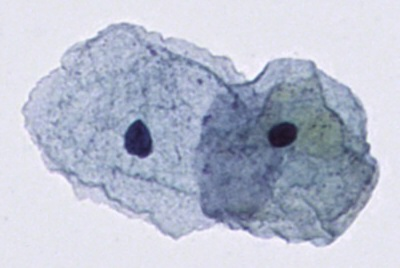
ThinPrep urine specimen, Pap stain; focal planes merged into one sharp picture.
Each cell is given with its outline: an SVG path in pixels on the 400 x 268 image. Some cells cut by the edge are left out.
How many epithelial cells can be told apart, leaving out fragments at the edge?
2 superficial squamous cells.
Superficial squamous epithelial cell at d="M30 92L22 116L28 134L39 147L47 169L65 176L71 183L76 197L86 202L110 205L118 213L154 224L170 238H182L191 232L205 230L216 222H224L254 209L269 192L270 184L282 162V150L274 135V121L268 104L256 86L244 80L229 57L216 56L180 38H164L131 22L111 24L89 40L79 42L65 51L60 68L43 77Z"
Superficial squamous epithelial cell at d="M276 58L264 66L262 74L254 81L228 89L219 95L209 108L202 128L201 146L194 160L198 199L209 219L228 228L248 230L258 238H280L288 242H306L318 248H326L352 224L360 210L368 204L378 184L380 166L372 158L368 148L365 108L348 88L317 69L310 60Z"